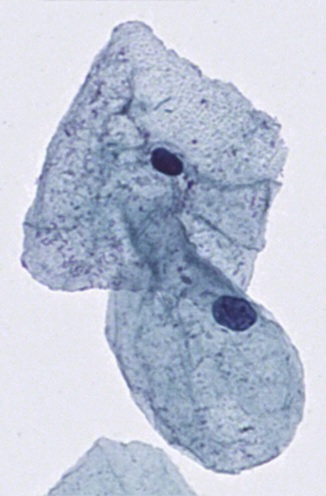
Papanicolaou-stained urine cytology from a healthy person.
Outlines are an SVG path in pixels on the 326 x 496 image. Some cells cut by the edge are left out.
Superficial squamous cell at d="M123 22L116 27L107 46L96 56L84 85L77 92L48 146L37 182L35 201L23 223L25 238L21 263L30 275L53 290L77 292L92 288L142 292L154 288H175L202 300H216L221 296L243 292L253 277L255 258L265 246L269 208L281 186L279 176L287 160L281 125L267 113L253 108L233 84L207 78L199 68L167 48L146 23L137 20Z"
Superficial squamous cell at d="M156 218L138 230L135 242L139 258L111 290L105 318L106 340L115 354L135 404L143 410L169 446L219 474H238L247 468L260 466L277 458L289 446L301 422L305 407V376L301 359L289 336L272 315L235 287L213 262L202 257L193 248L177 221Z"
Cells identified: 2 superficial squamous cells.